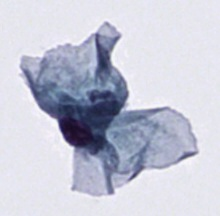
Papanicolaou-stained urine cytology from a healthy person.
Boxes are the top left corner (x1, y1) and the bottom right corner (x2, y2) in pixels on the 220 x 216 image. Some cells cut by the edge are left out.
Superficial squamous cells: x1=20, y1=22, x2=128, y2=148; x1=58, y1=106, x2=200, y2=198
Cells identified: 2 superficial squamous cells.